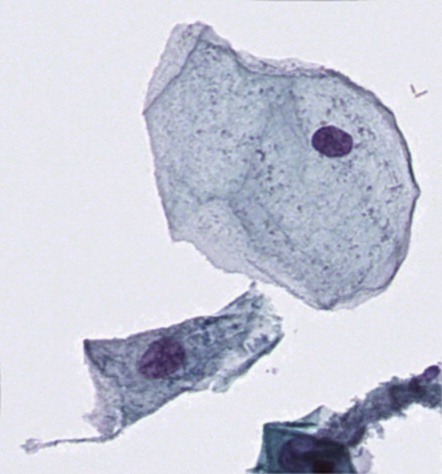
Touching or overlapping cells in a urine cytology slide.
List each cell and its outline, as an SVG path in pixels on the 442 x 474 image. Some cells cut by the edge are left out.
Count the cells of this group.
In this view: 2 superficial squamous cells.
Superficial squamous cell at d="M175 26L149 81L143 108L151 142L155 184L172 240L192 243L222 271L242 273L258 281L279 285L315 309H352L383 293L409 250L413 210L421 193L413 174L409 148L392 111L374 93L329 67L303 63L297 59H261L233 48L229 41L207 23H181Z"
Superficial squamous cell at d="M264 294L259 290H251L214 315L189 318L171 327L151 329L121 339L86 340L83 343V354L95 386V403L87 414V420L99 432L96 440L115 439L127 426L155 413L183 393H199L208 388L225 391L232 382L246 374L257 359L277 347L283 339V323Z"